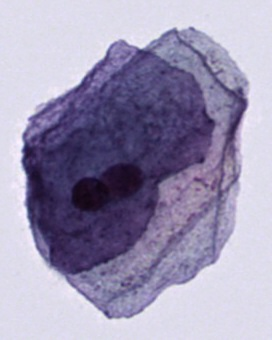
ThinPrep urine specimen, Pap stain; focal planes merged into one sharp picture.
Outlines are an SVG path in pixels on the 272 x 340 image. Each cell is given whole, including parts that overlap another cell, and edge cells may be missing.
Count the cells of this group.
2 superficial squamous cells.
- d="M120 39L111 44L106 56L92 66L81 83L27 118L23 131L21 166L37 209L38 232L46 245L48 261L56 271L73 274L88 272L127 252L146 228L149 215L160 195L158 185L188 168L204 164L211 146L215 121L207 114L205 100L195 76L133 48Z": superficial squamous epithelial cell
- d="M194 28L183 31L170 28L120 67L101 89L72 101L57 126L46 134L32 139L30 143L28 220L41 257L78 294L112 319L140 316L171 285L191 283L200 272L216 262L231 240L236 227L241 189V131L249 103L251 80L226 49Z": superficial squamous epithelial cell